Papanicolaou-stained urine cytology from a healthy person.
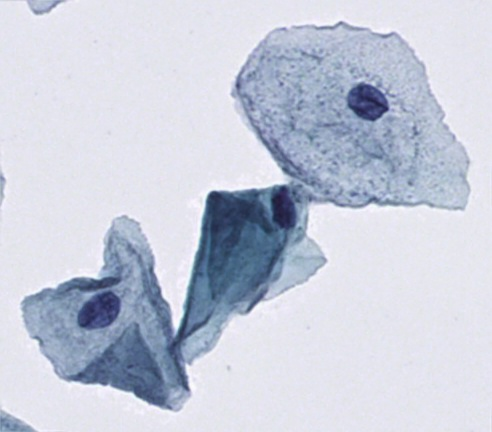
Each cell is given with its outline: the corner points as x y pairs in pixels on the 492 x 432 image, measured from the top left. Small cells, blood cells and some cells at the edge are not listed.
Superficial squamous epithelial cell at [259 43 236 78 232 89 236 106 246 126 267 147 283 173 306 193 311 202 334 204 344 208 362 208 370 204 424 205 454 212 467 206 470 196 468 155 444 121 442 106 437 103 428 86 424 64 402 36 396 32 382 34 339 22 330 26 276 28]
Superficial squamous epithelial cell at [306 186 277 184 267 188 246 188 232 192 216 190 208 195 202 219 200 244 186 290 184 314 172 345 172 356 177 363 185 366 208 354 218 344 232 317 250 311 260 301 300 285 325 264 325 253 308 238 306 232 308 211 313 203 312 194]
Superficial squamous epithelial cell at [120 216 110 224 104 238 102 272 97 276 72 278 54 288 26 296 20 305 24 327 38 342 42 354 50 360 61 379 82 384 112 386 131 392 152 404 169 410 179 410 189 398 190 389 184 365 176 350 172 312 160 290 154 254 147 238 136 221 128 216]
Cells identified: 3 superficial squamous cells.